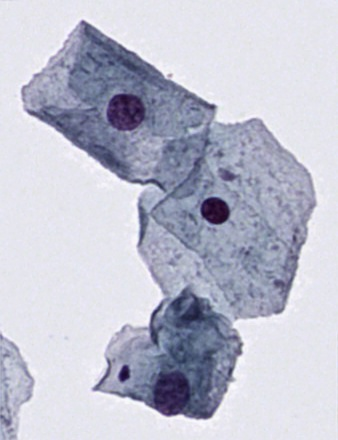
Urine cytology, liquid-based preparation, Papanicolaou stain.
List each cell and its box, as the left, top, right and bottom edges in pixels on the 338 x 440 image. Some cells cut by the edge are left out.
Superficial squamous cell at left=21, top=22, right=217, bottom=196
Superficial squamous cell at left=137, top=118, right=317, bottom=320
Superficial squamous cell at left=95, top=290, right=243, bottom=420
Cells identified: 3 superficial squamous cells.